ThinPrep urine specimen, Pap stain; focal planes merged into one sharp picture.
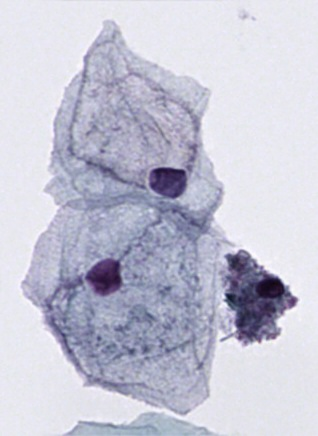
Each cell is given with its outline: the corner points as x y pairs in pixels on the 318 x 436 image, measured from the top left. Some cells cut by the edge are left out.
1. Superficial squamous epithelial cell: [107 20 85 55 82 71 65 90 55 116 53 150 49 160 51 179 45 191 61 206 73 206 90 212 106 212 122 206 143 208 181 233 198 234 211 225 213 214 225 197 223 185 217 180 203 149 201 120 211 94 193 78 171 74 135 55 127 48 119 26]
2. Superficial squamous epithelial cell: [63 203 47 230 39 236 31 268 21 283 22 291 42 312 45 326 57 339 85 386 98 386 109 392 131 396 149 406 164 408 180 416 191 414 209 398 211 364 217 342 216 320 223 287 221 260 231 247 226 235 203 214 183 208 162 208 139 198 105 196]
2 superficial squamous cells.